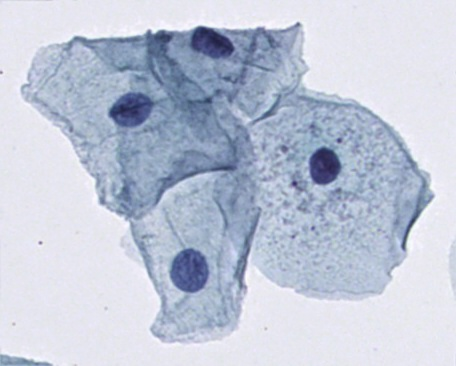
Papanicolaou-stained urine cytology from a healthy person.
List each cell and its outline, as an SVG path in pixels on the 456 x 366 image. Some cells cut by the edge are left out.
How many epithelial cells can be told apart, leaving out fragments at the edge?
4 superficial squamous cells.
- d="M308 69L302 55L304 29L298 24L282 29L196 27L191 31H159L148 39V51L154 73L185 116L194 122H216L230 134L234 145L242 147L249 155L252 146L244 123L264 118L277 110L287 96L301 87Z": superficial squamous epithelial cell
- d="M42 47L30 65L28 79L21 88L20 95L25 102L62 129L76 149L86 171L95 178L98 199L108 210L127 219H135L152 211L163 194L178 182L211 171L239 167L249 161L250 143L243 121L232 110L213 102L206 91L187 75L182 65L171 55L164 34L96 39L76 37L64 43Z": superficial squamous epithelial cell
- d="M295 87L280 97L275 108L246 127L243 159L236 167L222 172L219 176L218 199L233 239L248 253L252 265L276 284L313 299L359 301L376 296L388 286L394 267L406 259V237L414 221L434 197L430 175L417 166L403 138L367 108L351 99H340L335 95L312 91L302 86Z": superficial squamous epithelial cell
- d="M249 161L211 173L196 171L180 175L153 204L137 209L128 217L132 243L160 295V310L152 321L150 330L154 336L166 343L197 345L227 337L238 327L246 295V273L250 263L252 239L260 218L258 182Z": superficial squamous epithelial cell